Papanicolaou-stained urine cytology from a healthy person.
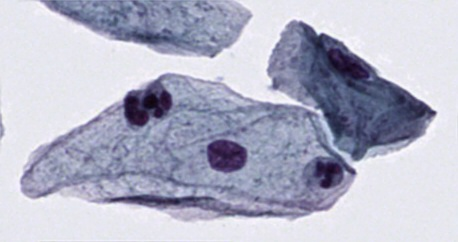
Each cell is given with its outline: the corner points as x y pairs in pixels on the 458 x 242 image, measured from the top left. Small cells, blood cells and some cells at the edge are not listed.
- [285 27 267 63 270 83 275 91 301 105 318 109 324 114 333 145 342 156 356 163 369 157 388 155 403 149 425 133 435 118 435 111 393 82 379 77 369 63 335 37 319 34 301 21 293 21]: superficial squamous cell
- [21 177 22 191 27 197 34 199 55 193 101 205 146 207 181 221 209 221 223 217 299 219 303 215 326 211 353 185 355 170 330 151 327 129 317 113 288 103 254 101 241 96 220 81 165 73 147 83 143 89 127 93 122 102 107 108 86 124 73 128 35 150]: superficial squamous cell
In this view: 2 superficial squamous cells.